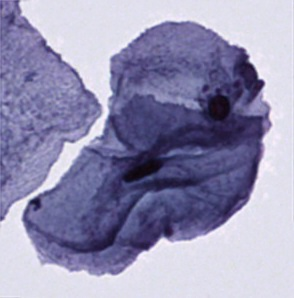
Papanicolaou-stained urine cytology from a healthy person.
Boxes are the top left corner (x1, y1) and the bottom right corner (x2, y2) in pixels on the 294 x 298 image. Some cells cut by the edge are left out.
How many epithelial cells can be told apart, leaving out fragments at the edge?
In this view: 2 superficial squamous cells.
Superficial squamous cells: x1=109, y1=21, x2=271, y2=155; x1=23, y1=95, x2=263, y2=275